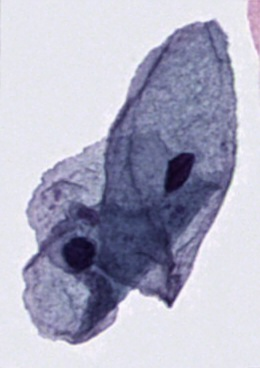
Papanicolaou-stained urine cytology from a healthy person.
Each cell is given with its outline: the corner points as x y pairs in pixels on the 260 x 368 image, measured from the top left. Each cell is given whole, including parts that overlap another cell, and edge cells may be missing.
Superficial squamous cell at [212 20 196 22 176 30 162 46 147 54 134 74 128 98 113 120 106 139 106 180 98 212 100 262 114 277 132 288 138 288 142 294 165 306 172 306 184 288 202 240 219 214 236 168 238 119 234 69 228 54 228 38 221 26]
Superficial squamous cell at [156 139 147 139 141 148 130 140 106 138 87 148 82 154 60 161 42 174 26 208 28 222 38 237 38 251 22 269 26 284 22 292 22 302 41 337 82 344 103 333 116 322 120 303 129 292 138 288 149 271 168 254 168 238 154 210 164 193 166 153]
2 superficial squamous cells.